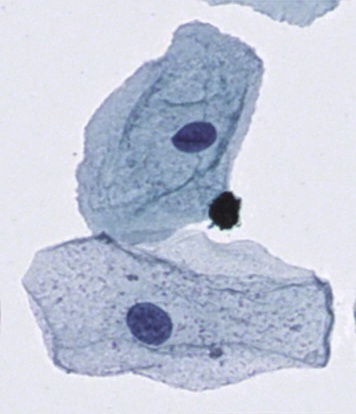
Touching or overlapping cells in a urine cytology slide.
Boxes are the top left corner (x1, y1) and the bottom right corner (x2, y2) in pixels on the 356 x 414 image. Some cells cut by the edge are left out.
1. Superficial squamous cell: x1=76, y1=21, x2=264, y2=247
2. Superficial squamous cell: x1=22, y1=229, x2=336, y2=391
In this view: 2 superficial squamous cells.